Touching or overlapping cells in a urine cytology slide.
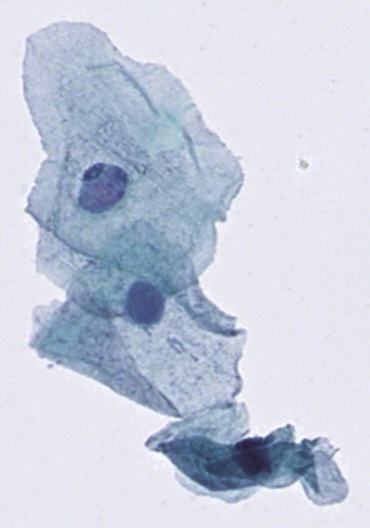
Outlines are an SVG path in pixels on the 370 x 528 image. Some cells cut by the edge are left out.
1. Superficial squamous epithelial cell: d="M37 31L27 42L23 63V94L47 154V160L40 166L25 208L41 227V239L35 256L37 270L88 304L96 303L98 295L95 285L100 280H108L114 287L122 290L140 289L157 294H173L195 283L215 256V224L226 218L234 197L241 190L243 172L238 161L225 144L206 127L184 86L163 66L127 59L104 33L83 22H58Z"
2. Superficial squamous epithelial cell: d="M34 312L31 346L39 356L89 376L117 394H123L165 416L186 418L214 406L232 404L243 390V380L237 365L245 344V330L232 316L219 310L206 297L185 250L175 240L147 222H136L119 230L99 255L84 263L73 274L65 301L43 305Z"
3. Superficial squamous epithelial cell: d="M146 443L151 451L163 454L171 460L179 472L181 486L197 494L217 496L233 504L250 497L259 488H285L297 483L313 466V455L307 442L298 440L293 426H283L265 436L249 435V412L247 406L241 402L210 406L183 420L167 424Z"
4. Superficial squamous epithelial cell: d="M305 438L297 445L293 454V468L300 493L311 506L338 508L351 494V486L340 468L338 451L334 444L325 438Z"
4 superficial squamous cells.